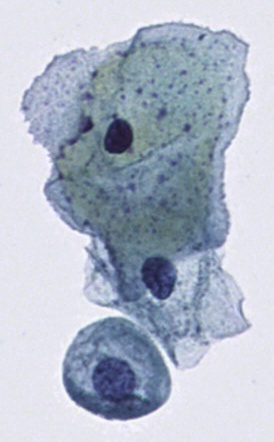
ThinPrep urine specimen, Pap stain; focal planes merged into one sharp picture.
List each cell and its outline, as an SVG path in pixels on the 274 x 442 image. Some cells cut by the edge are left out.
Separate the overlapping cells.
3 superficial squamous cells.
1. Superficial squamous epithelial cell: d="M59 55L49 63L24 95L21 111L27 120L31 137L51 156L53 171L43 191L62 220L81 233L99 238L113 251L127 257L186 261L205 251H217L224 246L231 227L223 189L225 152L239 129L243 107L250 92L245 71L249 47L244 40L231 31H211L203 25L163 23L139 29L132 40L125 43H113L105 49H77Z"
2. Superficial squamous epithelial cell: d="M150 175L147 187L141 195L129 199H113L109 203L103 223L93 233V239L87 247L83 291L85 297L93 303L110 307L135 322L142 332L159 343L173 366L191 369L205 357L215 342L247 331L250 321L243 311V292L223 266L220 245L204 222L190 209L182 186L173 178Z"
3. Superficial squamous epithelial cell: d="M109 317L88 325L75 336L63 362V385L74 402L83 409L112 421H130L153 413L168 400L171 393V371L161 351L143 329L125 317Z"